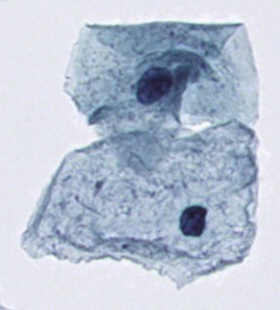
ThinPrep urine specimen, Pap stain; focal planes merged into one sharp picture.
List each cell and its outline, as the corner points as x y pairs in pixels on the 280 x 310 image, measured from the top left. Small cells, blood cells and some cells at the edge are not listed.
Superficial squamous cell at [242 24 194 25 158 21 138 25 86 25 72 50 70 64 66 69 64 89 88 122 115 144 124 163 138 172 146 173 168 155 182 125 251 127 257 122 260 110 258 73 248 32]
Superficial squamous cell at [248 125 228 123 200 131 188 131 176 123 163 123 109 135 76 149 62 159 58 171 38 200 20 243 30 257 50 255 70 263 86 263 96 259 123 259 164 276 178 287 186 287 201 277 241 263 254 245 258 234 256 213 260 193 256 159 258 139]
2 superficial squamous cells.